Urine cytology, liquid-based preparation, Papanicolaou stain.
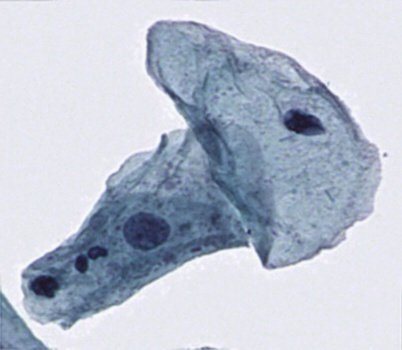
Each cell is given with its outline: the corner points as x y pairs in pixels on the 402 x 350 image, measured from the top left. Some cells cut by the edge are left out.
- [151 26 147 32 145 58 149 77 166 92 178 112 191 125 193 135 209 158 213 179 240 210 249 229 251 243 264 268 282 269 313 258 327 249 333 249 343 241 348 228 372 213 373 196 381 179 377 148 365 139 345 103 333 95 324 82 304 70 285 53 243 43 231 35 195 21 159 21]: superficial squamous cell
- [255 139 247 131 234 125 205 121 193 127 167 131 153 152 137 153 125 159 120 169 108 178 104 193 77 233 23 270 21 287 27 315 39 323 55 323 68 328 75 321 123 303 147 283 195 257 222 249 239 249 255 243 257 235 269 231 273 221 273 190 266 179 261 151]: superficial squamous cell
Cells identified: 2 superficial squamous cells.